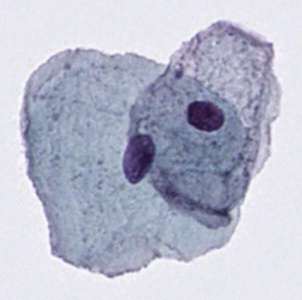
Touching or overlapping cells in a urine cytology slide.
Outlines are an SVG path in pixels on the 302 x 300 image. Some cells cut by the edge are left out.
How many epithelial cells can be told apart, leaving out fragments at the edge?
2 superficial squamous cells.
- d="M226 20H220L196 33L179 46L169 59L167 68L144 87L129 110V137L123 154L125 174L131 182H147L173 210L205 224H213L239 211L252 178L270 158L271 126L281 108V86L273 70L275 50L272 44L254 32Z": superficial squamous epithelial cell
- d="M29 76L19 120L25 147V166L47 214L49 248L54 256L89 272L116 278L121 274L143 270L155 258L188 262L209 250L221 247L228 241L239 224V209L251 180L245 161L249 129L231 102L197 80L193 74L172 66L163 68L159 62L130 52L105 54L90 48L67 50L40 65Z": superficial squamous epithelial cell